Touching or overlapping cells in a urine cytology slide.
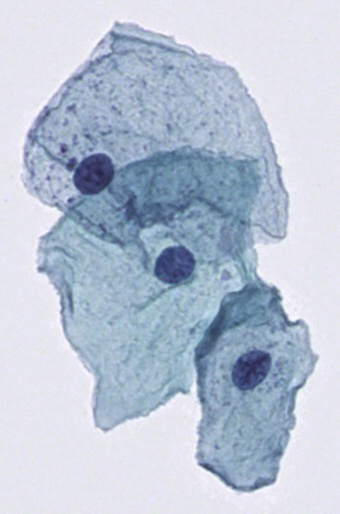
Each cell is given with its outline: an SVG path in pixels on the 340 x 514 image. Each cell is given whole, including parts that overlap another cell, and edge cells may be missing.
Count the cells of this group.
3 superficial squamous cells.
- d="M29 129L24 145L22 169L25 188L46 205L61 209L78 229L93 238L119 247H131L144 230L158 225H175L194 244L214 241L226 253H244L257 243H278L288 235L286 190L278 174L270 136L261 113L246 91L240 75L229 65L182 46L162 33H152L134 23H116L94 48L87 62L74 71L73 76L46 103Z": superficial squamous epithelial cell
- d="M247 161L219 157L212 152L191 147L146 155L117 169L108 184L98 192L78 197L56 225L39 239L36 245V267L57 288L63 331L69 344L96 380L92 396V413L100 429H112L127 419L141 417L170 397L188 390L221 338L261 309L267 287L256 273L258 255L254 249L256 240L252 229V209L260 188V176L257 169Z": superficial squamous epithelial cell
- d="M258 278L223 298L217 314L194 352V364L198 374L196 388L202 405L196 461L220 477L227 486L242 493H251L260 487L271 485L277 478L290 431L296 423V396L318 362L307 325L302 321H290L282 309L280 291Z": superficial squamous epithelial cell